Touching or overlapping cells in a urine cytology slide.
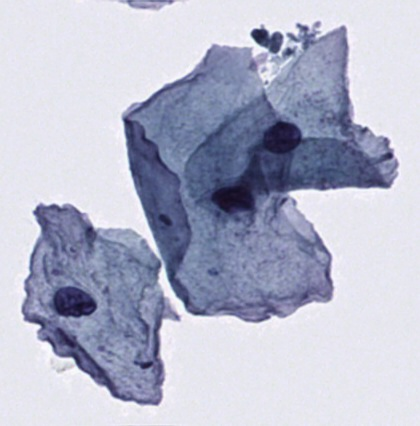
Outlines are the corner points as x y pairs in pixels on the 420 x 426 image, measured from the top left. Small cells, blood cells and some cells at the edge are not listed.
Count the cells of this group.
Cells identified: 3 superficial squamous cells.
1. Superficial squamous cell: [345 27 333 29 324 37 308 42 288 67 266 85 260 99 230 115 197 148 183 170 184 197 201 200 222 213 237 215 250 212 282 191 290 189 384 189 392 185 396 179 398 163 388 139 369 132 366 127 352 121 348 33]
2. Superficial squamous cell: [230 42 214 46 196 70 170 82 148 102 128 107 124 112 123 139 135 192 158 250 163 271 176 297 188 313 194 316 235 317 245 324 270 317 282 318 309 303 332 305 334 287 332 257 324 243 297 211 294 197 288 189 294 143 291 120 271 107 251 62 251 50 242 44]
3. Superficial squamous cell: [39 203 34 213 40 225 40 237 30 256 30 273 24 283 26 299 22 304 22 316 28 323 37 325 37 337 51 346 56 354 74 359 82 371 114 396 152 407 158 405 162 400 162 384 166 374 160 357 160 327 164 317 177 312 177 307 167 299 160 286 160 261 146 241 133 231 97 229 84 213 72 205]